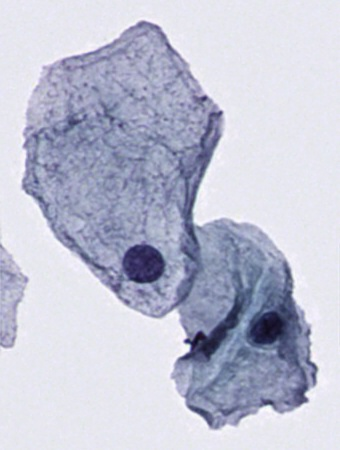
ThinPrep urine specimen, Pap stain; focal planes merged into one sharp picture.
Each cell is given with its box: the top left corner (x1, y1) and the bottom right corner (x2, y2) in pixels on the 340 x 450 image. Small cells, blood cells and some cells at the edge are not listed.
- x1=22, y1=21, x2=224, y2=317: superficial squamous cell
- x1=172, y1=219, x2=318, y2=429: superficial squamous cell
In this view: 2 superficial squamous cells.